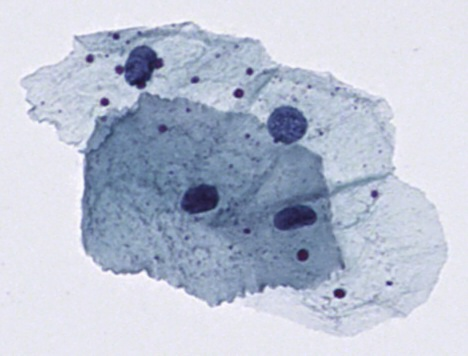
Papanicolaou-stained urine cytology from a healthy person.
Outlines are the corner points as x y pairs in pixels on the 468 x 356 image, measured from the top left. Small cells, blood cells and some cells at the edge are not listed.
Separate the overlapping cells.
Cells identified: 4 superficial squamous cells.
1. Superficial squamous epithelial cell: [277 60 260 43 253 40 229 39 209 33 189 22 176 22 151 28 130 27 71 37 69 48 62 57 33 71 18 84 27 96 27 117 32 121 42 122 49 135 61 147 75 146 82 154 96 161 123 165 147 184 161 187 185 186 194 183 186 184 196 166 224 140 263 92 277 71]
2. Superficial squamous epithelial cell: [395 112 381 100 359 90 280 67 262 68 247 81 236 102 209 126 193 156 193 172 199 195 214 218 234 237 249 246 244 241 246 238 299 212 340 197 386 186 395 168]
3. Superficial squamous epithelial cell: [94 132 84 158 82 246 101 269 114 274 144 272 154 280 165 280 176 288 182 288 212 306 221 306 246 292 256 292 268 286 312 286 326 280 338 268 340 248 330 222 330 188 322 172 320 158 304 147 276 142 264 124 250 113 222 112 189 100 165 100 155 96 142 96 126 111 105 117]
4. Superficial squamous epithelial cell: [438 213 425 195 393 174 335 186 326 184 318 196 292 201 277 224 276 240 272 245 242 250 239 253 250 274 249 291 252 294 246 302 256 312 276 315 305 328 336 336 355 336 384 320 403 318 430 296 446 262 448 248]